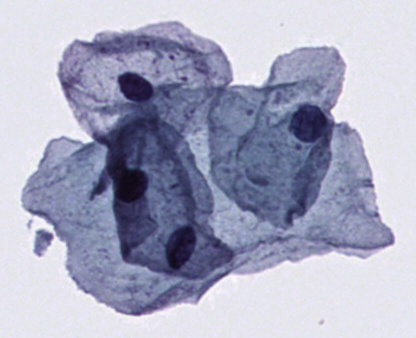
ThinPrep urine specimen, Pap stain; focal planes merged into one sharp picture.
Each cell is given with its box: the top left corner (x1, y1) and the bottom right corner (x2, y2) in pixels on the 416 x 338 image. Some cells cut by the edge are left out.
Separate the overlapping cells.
4 superficial squamous cells.
1. Superficial squamous epithelial cell: x1=58, y1=21, x2=234, y2=159
2. Superficial squamous epithelial cell: x1=205, y1=47, x2=346, y2=229
3. Superficial squamous epithelial cell: x1=106, y1=78, x2=395, y2=285
4. Superficial squamous epithelial cell: x1=22, y1=113, x2=232, y2=315